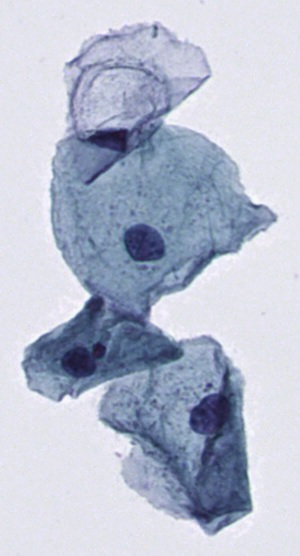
Urine cytology, liquid-based preparation, Papanicolaou stain.
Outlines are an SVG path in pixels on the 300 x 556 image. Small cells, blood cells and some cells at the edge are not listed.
1. Superficial squamous cell: d="M203 51L181 41L167 27L157 22H138L110 34L87 39L78 55L64 67V81L68 88L66 122L70 134L58 146L75 154L79 174L85 178H93L122 156L146 145L158 132L164 118L210 77V66Z"
2. Superficial squamous cell: d="M154 116L134 124L113 122L92 130L72 132L56 144V154L52 160L50 224L63 259L82 286L91 293L104 296L121 315L134 320H146L151 306L157 299L184 289L220 254L238 251L250 238L276 220L271 209L253 202L246 196L240 170L232 158L213 141L188 128L166 124Z"
3. Superficial squamous cell: d="M178 343L146 319L125 313L106 297L95 296L78 315L42 334L25 350L22 370L30 390L54 402H61L111 378L126 376L170 361L178 354Z"
4. Superficial squamous cell: d="M170 338L155 352L128 362L123 372L106 384L98 401V418L105 426L124 436H130L136 444L122 465V476L129 487L158 510L178 520H194L207 535L214 536L252 510L246 432L242 418L246 380L213 337L200 336L178 342Z"
Cells identified: 4 superficial squamous cells.